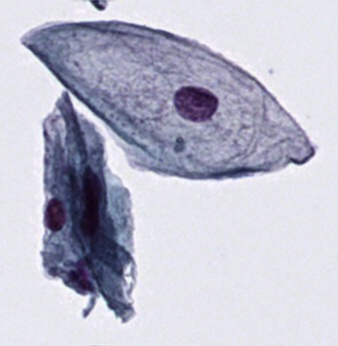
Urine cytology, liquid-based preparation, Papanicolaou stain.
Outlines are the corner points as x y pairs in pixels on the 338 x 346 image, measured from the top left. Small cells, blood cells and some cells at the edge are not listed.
1. Superficial squamous cell: [21 38 26 48 49 67 50 72 66 89 109 127 124 149 128 162 140 171 187 179 236 179 275 173 287 165 303 165 315 154 315 147 297 121 254 76 207 45 193 39 151 27 108 19 51 21 27 31]
2. Superficial squamous cell: [64 91 56 99 54 109 45 117 43 123 43 273 48 277 61 278 80 295 90 297 100 293 116 317 127 323 135 316 131 294 137 275 133 252 135 220 131 194 120 177 107 165 102 135 92 122 78 114 73 97]
In this view: 2 superficial squamous cells.